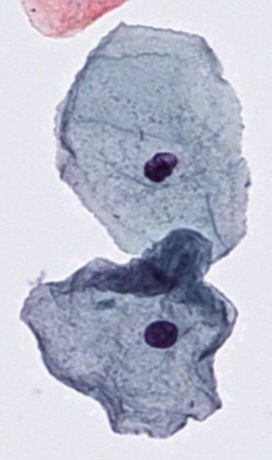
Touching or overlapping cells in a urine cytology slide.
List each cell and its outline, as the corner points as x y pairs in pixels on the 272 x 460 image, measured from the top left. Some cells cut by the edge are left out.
- [119 24 93 49 56 110 56 170 81 203 98 218 120 250 140 257 165 275 172 284 192 284 202 279 211 264 226 256 246 234 250 170 242 154 240 104 222 74 220 60 202 37 164 28]: superficial squamous cell
- [34 288 23 304 20 319 35 335 43 364 53 377 97 400 104 407 110 425 116 433 168 438 183 429 190 420 200 422 221 408 222 399 218 394 214 357 231 334 238 311 219 289 202 282 201 275 189 260 184 269 177 270 164 259 151 254 133 258 125 264 106 258 95 258 60 282 40 284]: superficial squamous cell
In this view: 2 superficial squamous cells.